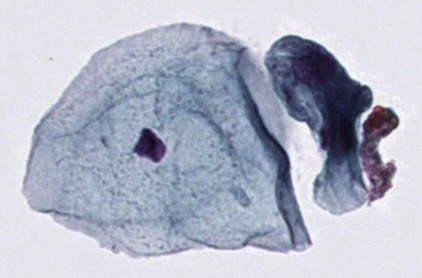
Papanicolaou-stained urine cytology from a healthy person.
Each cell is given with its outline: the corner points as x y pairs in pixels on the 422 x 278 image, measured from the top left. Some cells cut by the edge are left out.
- [285 35 273 43 266 52 263 61 265 71 279 101 294 118 311 129 323 153 323 169 313 183 314 201 327 212 344 215 361 207 367 199 359 167 359 138 363 136 359 117 372 106 373 93 367 85 361 85 350 78 338 60 319 43 297 35]: superficial squamous cell
- [35 127 23 179 23 195 30 207 39 213 46 213 68 229 91 236 99 245 115 253 131 257 154 257 203 247 229 251 253 247 273 253 302 253 311 245 311 237 291 183 289 155 285 149 285 139 291 125 261 59 248 46 227 33 205 25 175 23 125 37 94 54 59 101]: superficial squamous cell
Cells identified: 2 superficial squamous cells.